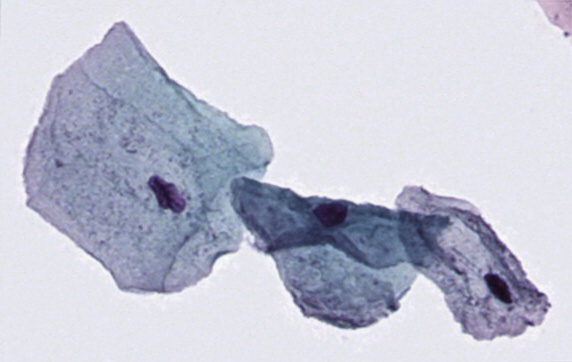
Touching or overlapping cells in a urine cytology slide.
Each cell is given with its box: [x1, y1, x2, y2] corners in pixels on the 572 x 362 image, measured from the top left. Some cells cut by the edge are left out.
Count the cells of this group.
3 superficial squamous cells.
1. Superficial squamous epithelial cell: [24, 21, 274, 293]
2. Superficial squamous epithelial cell: [230, 175, 434, 329]
3. Superficial squamous epithelial cell: [392, 185, 550, 341]